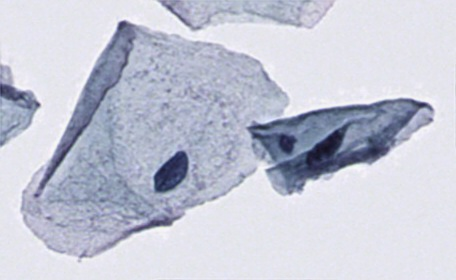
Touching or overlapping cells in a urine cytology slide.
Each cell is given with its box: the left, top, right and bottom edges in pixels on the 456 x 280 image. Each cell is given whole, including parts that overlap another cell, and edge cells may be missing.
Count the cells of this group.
In this view: 2 superficial squamous cells.
Superficial squamous cells: left=22, top=20, right=288, bottom=258; left=248, top=98, right=434, bottom=196